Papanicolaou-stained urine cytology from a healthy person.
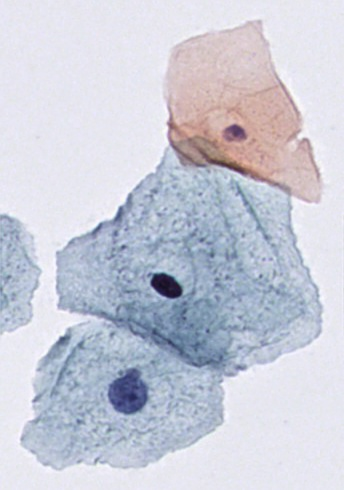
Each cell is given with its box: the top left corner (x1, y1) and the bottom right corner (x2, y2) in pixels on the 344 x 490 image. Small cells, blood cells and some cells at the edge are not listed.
- x1=164, y1=19, x2=322, y2=203: superficial squamous epithelial cell
- x1=56, y1=137, x2=322, y2=377: superficial squamous epithelial cell
- x1=20, y1=289, x2=232, y2=469: superficial squamous epithelial cell
3 superficial squamous cells.